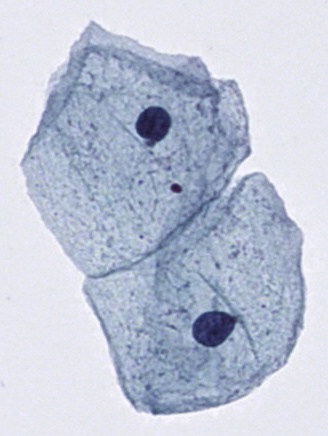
Urine cytology, liquid-based preparation, Papanicolaou stain.
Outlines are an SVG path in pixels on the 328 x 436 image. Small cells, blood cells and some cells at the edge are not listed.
Superficial squamous cell at d="M93 22L72 46L68 62L50 78L44 114L28 142L20 165L26 178V189L64 252L86 275L107 276L157 255L179 236L192 230L206 210L223 195L235 170L252 151L248 130V114L237 83L229 78L211 77L205 63L196 56L161 54L134 39L111 34Z"
Superficial squamous cell at d="M264 174L250 172L238 179L228 190L203 201L190 216L165 234L151 257L135 261L114 260L87 278L84 296L104 330L118 383L138 412L189 414L230 404L256 390L288 362L304 328L308 291L302 274L304 234L291 221L284 203Z"
In this view: 2 superficial squamous cells.